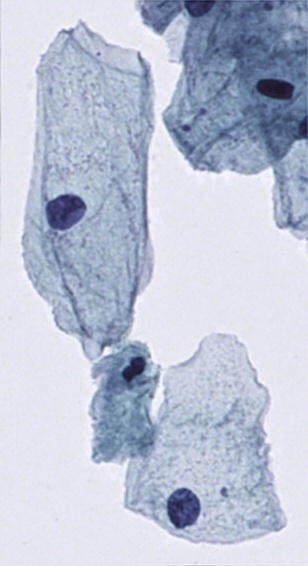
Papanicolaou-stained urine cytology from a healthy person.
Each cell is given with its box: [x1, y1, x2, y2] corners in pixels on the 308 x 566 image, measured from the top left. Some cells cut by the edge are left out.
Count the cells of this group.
Cells identified: 4 superficial squamous cells.
Superficial squamous cell at [162, 1, 307, 231]
Superficial squamous cell at [22, 23, 156, 361]
Superficial squamous cell at [90, 341, 160, 463]
Superficial squamous cell at [124, 333, 286, 544]